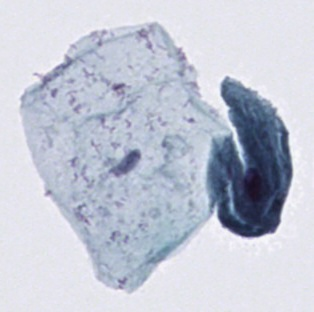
Touching or overlapping cells in a urine cytology slide.
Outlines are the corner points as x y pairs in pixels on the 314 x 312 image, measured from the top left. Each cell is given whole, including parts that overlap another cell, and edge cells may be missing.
- [156 22 100 30 85 36 70 46 62 63 23 92 19 106 25 138 35 168 45 182 47 196 55 202 71 228 87 246 98 280 121 292 137 290 159 262 188 245 219 206 228 200 233 180 241 166 229 126 223 116 207 104 199 92 196 70 164 27]: superficial squamous epithelial cell
- [224 78 219 92 240 139 245 162 241 164 235 150 225 140 217 138 211 150 207 190 213 205 219 210 222 225 241 237 260 238 273 233 281 224 285 198 293 178 289 134 284 121 269 100 239 81]: superficial squamous epithelial cell
2 superficial squamous cells.